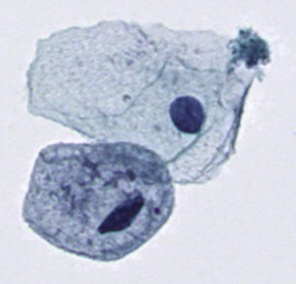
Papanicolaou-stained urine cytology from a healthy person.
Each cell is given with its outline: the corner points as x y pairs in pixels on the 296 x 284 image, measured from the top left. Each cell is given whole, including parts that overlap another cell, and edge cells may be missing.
1. Superficial squamous cell: [38 43 36 58 26 77 26 104 30 113 58 122 96 144 114 149 143 181 151 184 205 184 216 177 233 156 246 94 254 80 254 72 242 60 236 41 224 38 212 30 187 32 170 30 162 24 142 26 124 20 108 20 88 28 66 28]
2. Superficial squamous cell: [38 152 22 206 22 217 38 236 58 249 99 262 115 262 152 238 173 212 176 201 174 184 163 159 150 148 132 142 58 142]
2 superficial squamous cells.